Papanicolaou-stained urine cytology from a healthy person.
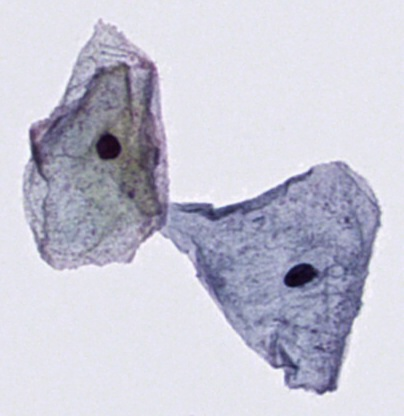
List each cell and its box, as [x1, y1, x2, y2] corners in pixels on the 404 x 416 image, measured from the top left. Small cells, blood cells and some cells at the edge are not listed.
- [22, 20, 170, 270]: superficial squamous epithelial cell
- [162, 160, 382, 394]: superficial squamous epithelial cell
Cells identified: 2 superficial squamous cells.